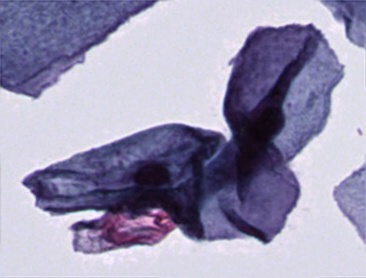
ThinPrep urine specimen, Pap stain; focal planes merged into one sharp picture.
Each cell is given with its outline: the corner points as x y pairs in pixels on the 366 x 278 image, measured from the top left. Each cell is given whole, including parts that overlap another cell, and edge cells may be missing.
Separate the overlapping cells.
Cells identified: 3 superficial squamous cells.
Superficial squamous epithelial cell at [312 25 292 23 283 27 262 26 253 29 243 49 231 63 231 79 223 100 223 116 233 140 243 149 251 168 277 165 291 160 311 139 319 135 331 113 331 93 343 79 345 71 325 38]
Superficial squamous epithelial cell at [227 139 223 133 183 123 166 123 117 139 109 145 77 153 64 161 30 173 21 184 32 193 41 210 54 215 101 209 107 211 108 215 142 218 153 215 158 209 173 224 191 227 199 220 199 209 213 189 209 167 226 147]
Superficial squamous epithelial cell at [163 193 162 209 189 239 219 241 248 237 267 245 281 233 299 201 301 187 295 173 286 166 274 148 266 143 233 139 203 167 197 177 183 186]